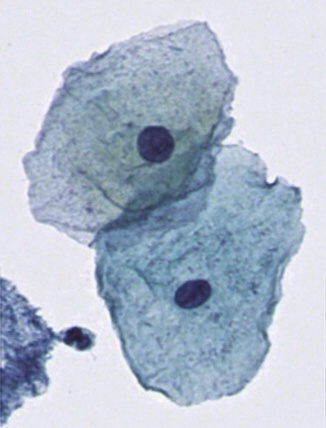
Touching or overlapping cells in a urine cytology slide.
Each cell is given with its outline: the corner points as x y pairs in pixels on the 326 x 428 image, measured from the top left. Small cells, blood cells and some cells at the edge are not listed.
1. Superficial squamous cell: [205 22 165 24 118 42 85 62 70 65 63 72 63 83 53 96 35 145 23 157 23 168 29 180 29 208 35 220 65 232 68 237 85 246 98 250 114 250 127 245 145 232 185 226 199 216 212 184 213 162 218 146 227 138 234 125 231 103 237 86 237 79 225 62 222 46 214 31]
2. Superficial squamous cell: [238 144 211 144 183 150 148 173 125 212 99 230 93 244 97 255 97 292 109 309 125 360 144 389 158 392 180 406 195 406 201 402 231 396 242 391 252 381 271 348 269 327 283 294 283 272 305 236 301 219 303 194 300 189 280 178 271 180 258 155]
2 superficial squamous cells.